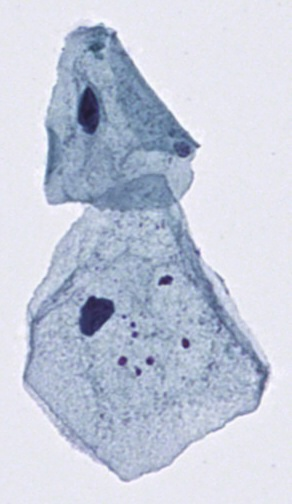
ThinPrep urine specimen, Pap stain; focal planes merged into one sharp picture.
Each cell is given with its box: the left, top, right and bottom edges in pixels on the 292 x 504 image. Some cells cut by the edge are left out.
Superficial squamous cells: left=44, top=24, right=198, bottom=210; left=22, top=174, right=270, bottom=482
2 superficial squamous cells.